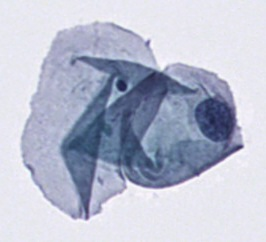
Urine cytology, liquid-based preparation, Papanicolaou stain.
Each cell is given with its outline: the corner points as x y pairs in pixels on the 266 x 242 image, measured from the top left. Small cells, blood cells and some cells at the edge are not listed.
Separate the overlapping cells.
Cells identified: 2 superficial squamous cells.
Superficial squamous epithelial cell at [219 75 185 63 173 63 161 73 149 73 136 86 116 98 104 114 97 140 99 159 114 163 124 178 133 185 174 187 205 173 241 150 243 135 237 120 233 95 229 85]
Superficial squamous epithelial cell at [106 21 63 29 55 35 41 66 39 85 31 101 29 121 21 137 23 162 33 175 33 181 52 204 75 219 88 219 97 214 105 201 124 189 127 184 125 169 143 154 141 139 157 115 167 91 167 79 157 71 149 43 142 36]